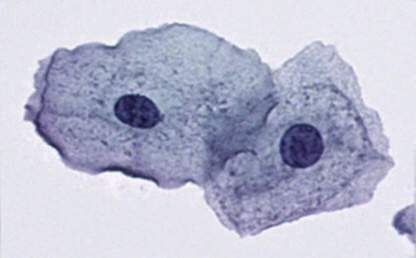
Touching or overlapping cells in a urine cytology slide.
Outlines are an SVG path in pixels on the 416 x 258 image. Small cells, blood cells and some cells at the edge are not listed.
1. Superficial squamous cell: d="M272 70L265 66L254 49L234 46L200 27L168 23L153 29L130 31L113 47L102 43H85L73 49H56L38 67L34 77L36 91L29 99L24 115L36 133L60 153L62 161L70 169L84 173L120 171L128 177L154 181L166 189H178L190 181L204 185L213 179L231 157L254 147L261 137L277 100Z"
2. Superficial squamous cell: d="M326 43H310L297 56L271 72L260 87L218 111L206 123L204 153L196 180L203 186L207 203L223 226L242 236L251 237L300 217L364 205L372 199L374 189L394 166L379 115L364 105L362 91L352 67L338 55L337 50Z"
Cells identified: 2 superficial squamous cells.